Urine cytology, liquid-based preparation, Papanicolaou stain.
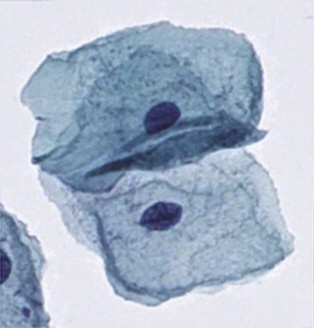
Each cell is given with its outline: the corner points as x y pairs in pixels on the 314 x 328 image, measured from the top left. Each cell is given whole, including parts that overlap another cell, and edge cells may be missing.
Superficial squamous epithelial cell at [255 48 244 35 225 28 178 28 171 22 162 20 125 28 87 43 77 50 52 52 21 90 21 102 37 120 37 131 31 144 31 161 37 168 53 174 73 188 102 192 129 170 165 170 201 159 215 150 239 148 253 143 261 136 257 124 263 111 263 69]
Superficial squamous epithelial cell at [154 50 137 55 118 71 104 77 83 111 39 163 41 183 49 199 58 206 60 218 67 223 68 233 73 240 98 253 104 264 105 276 114 292 123 300 133 301 144 307 189 294 213 296 230 285 254 283 269 276 295 252 294 239 283 220 269 170 249 154 245 146 243 117 247 113 247 107 234 98 213 94 209 91 204 77 175 58]
2 superficial squamous cells.